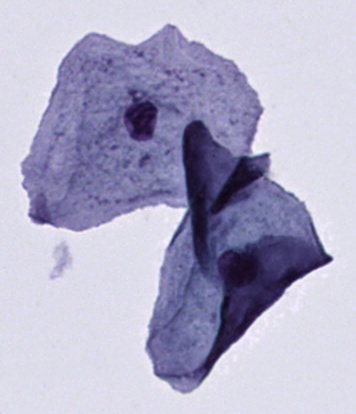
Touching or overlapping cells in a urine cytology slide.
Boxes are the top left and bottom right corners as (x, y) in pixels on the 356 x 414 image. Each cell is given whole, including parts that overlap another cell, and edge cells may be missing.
Superficial squamous cells: (21, 25), (262, 231); (144, 120), (329, 394)
In this view: 2 superficial squamous cells.